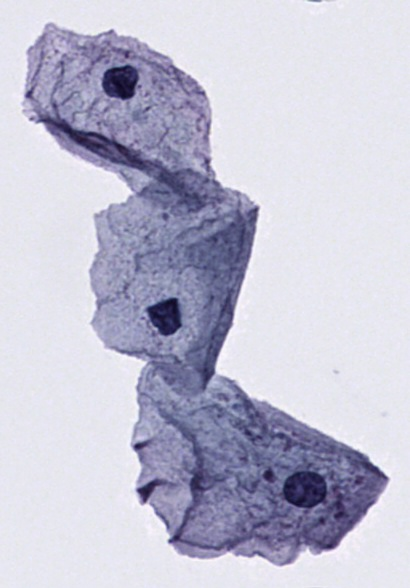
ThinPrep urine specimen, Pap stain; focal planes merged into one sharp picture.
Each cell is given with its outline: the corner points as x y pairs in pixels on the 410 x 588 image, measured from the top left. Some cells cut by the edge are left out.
- [47 24 39 40 27 52 29 67 23 94 23 112 31 122 44 123 61 148 93 166 115 173 135 194 161 208 201 210 216 201 221 194 221 186 211 172 211 109 205 90 192 77 177 68 170 57 153 52 143 42 129 36 119 36 111 30 97 36 81 36 54 24]: superficial squamous epithelial cell
- [175 172 147 191 130 196 124 202 111 204 96 214 95 229 99 250 89 268 89 280 97 307 91 322 107 348 113 352 147 360 177 390 187 394 199 394 215 372 217 356 233 323 241 284 251 256 259 208 241 192 223 188 209 176 196 172]: superficial squamous epithelial cell
- [141 370 135 389 139 419 129 440 141 463 141 474 136 482 135 494 138 501 150 506 165 522 169 544 181 556 197 560 213 560 225 554 261 556 273 564 287 566 296 561 305 550 313 554 331 552 363 520 389 486 388 476 365 454 331 439 267 402 251 399 231 378 216 374 215 368 210 364 189 362 177 356 156 356 147 361]: superficial squamous epithelial cell
In this view: 3 superficial squamous cells.